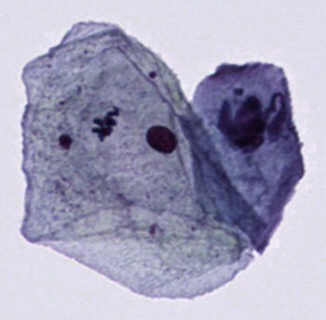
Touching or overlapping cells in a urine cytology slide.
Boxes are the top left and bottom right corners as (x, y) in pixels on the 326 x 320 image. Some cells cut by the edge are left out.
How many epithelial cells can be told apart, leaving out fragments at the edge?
2 superficial squamous cells.
Superficial squamous epithelial cell at (185, 62), (305, 254)
Superficial squamous epithelial cell at (21, 22), (255, 298)